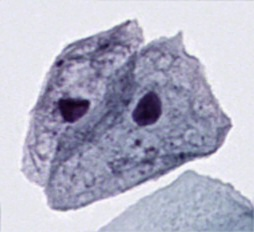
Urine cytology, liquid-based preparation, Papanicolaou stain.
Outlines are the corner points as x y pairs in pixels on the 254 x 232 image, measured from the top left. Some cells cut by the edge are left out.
- [136 21 129 20 111 30 71 42 61 50 49 68 41 86 39 100 29 114 29 131 23 148 21 172 31 182 49 186 58 173 66 169 83 150 103 138 126 116 137 92 137 56 143 44 143 32]: superficial squamous epithelial cell
- [182 35 174 34 147 42 120 67 97 109 72 125 55 152 43 184 47 202 53 210 76 210 94 201 117 196 158 179 192 160 206 158 224 142 231 129 231 118 223 112 214 98 203 65 186 51]: superficial squamous epithelial cell
- [253 208 250 201 231 185 190 170 127 208 107 224 107 229 128 231 253 220]: superficial squamous epithelial cell
Cells identified: 3 superficial squamous cells.